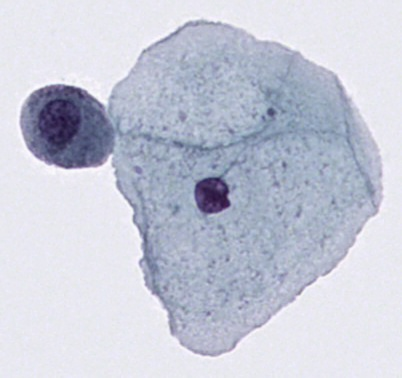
Papanicolaou-stained urine cytology from a healthy person.
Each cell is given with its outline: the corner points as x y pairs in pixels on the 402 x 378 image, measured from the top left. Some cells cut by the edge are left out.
- [25 99 19 125 23 141 35 157 63 169 92 169 106 162 113 147 115 131 103 106 95 97 81 88 57 83 45 85]: superficial squamous epithelial cell
- [195 20 185 23 175 33 155 42 142 52 130 73 116 85 110 95 107 117 113 130 111 164 115 185 131 203 133 222 141 233 140 267 145 285 166 308 171 335 191 352 216 357 232 350 249 331 266 324 305 287 339 265 363 226 381 207 383 167 376 143 362 115 333 72 311 63 275 41 259 41 231 25]: superficial squamous epithelial cell
Cells identified: 2 superficial squamous cells.